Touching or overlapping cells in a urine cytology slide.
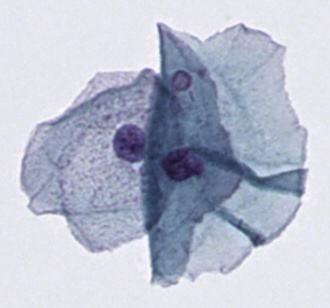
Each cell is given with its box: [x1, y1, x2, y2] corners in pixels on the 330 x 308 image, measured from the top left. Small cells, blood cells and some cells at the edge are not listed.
Superficial squamous cell at [140, 22, 307, 287]
Superficial squamous cell at [21, 68, 183, 252]
In this view: 2 superficial squamous cells.